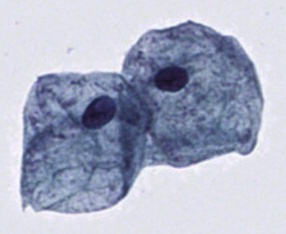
Urine cytology, liquid-based preparation, Papanicolaou stain.
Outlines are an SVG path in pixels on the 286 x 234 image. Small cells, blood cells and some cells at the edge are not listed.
Superficial squamous epithelial cell at d="M237 39L231 35L217 33L203 24L187 21L167 29H151L130 49L123 61L125 86L119 98V119L130 151L139 165L190 167L229 153L245 155L254 149L261 127L263 92L255 66Z"
Superficial squamous epithelial cell at d="M41 76L32 87L23 113V166L20 189L25 205L36 211H57L68 215L101 211L114 206L128 193L142 169L143 147L155 115L153 96L145 85L117 73H51Z"
2 superficial squamous cells.